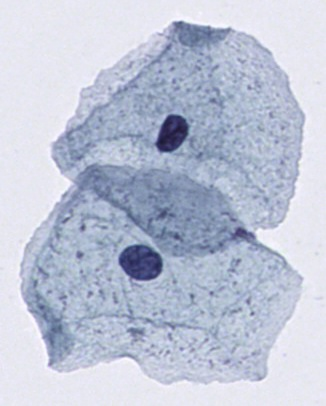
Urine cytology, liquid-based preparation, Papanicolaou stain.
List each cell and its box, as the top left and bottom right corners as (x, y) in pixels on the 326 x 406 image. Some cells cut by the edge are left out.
Superficial squamous cells: (51, 21), (305, 257); (21, 163), (303, 383)
In this view: 2 superficial squamous cells.